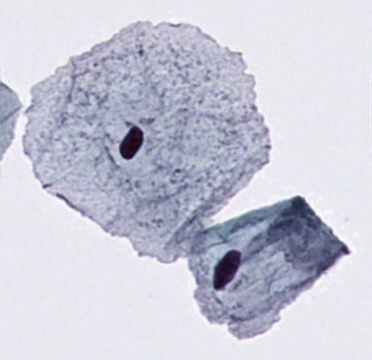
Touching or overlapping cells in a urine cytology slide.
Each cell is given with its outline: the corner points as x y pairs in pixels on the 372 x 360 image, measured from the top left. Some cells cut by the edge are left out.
- [136 22 88 52 70 59 52 76 32 86 32 102 26 114 26 131 22 147 32 161 35 177 46 192 76 212 88 216 112 236 126 237 140 255 157 258 162 262 174 262 188 256 204 242 217 213 270 158 270 136 256 106 256 80 247 73 242 54 224 49 214 38 192 24]: superficial squamous epithelial cell
- [300 195 284 198 200 230 191 245 190 268 197 281 194 294 202 311 212 322 226 324 229 332 240 340 249 341 267 334 281 321 282 311 287 305 317 282 333 264 349 256 350 250 333 227 324 222 313 206]: superficial squamous epithelial cell
Cells identified: 2 superficial squamous cells.